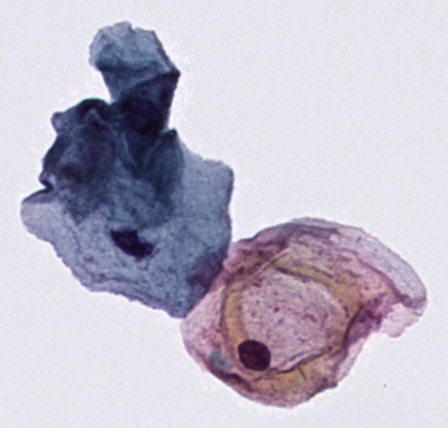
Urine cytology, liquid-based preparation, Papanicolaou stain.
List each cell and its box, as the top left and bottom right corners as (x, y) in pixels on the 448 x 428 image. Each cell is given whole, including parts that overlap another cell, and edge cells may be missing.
1. Superficial squamous epithelial cell: (90, 20), (180, 136)
2. Superficial squamous epithelial cell: (40, 96), (130, 218)
3. Superficial squamous epithelial cell: (20, 130), (234, 320)
4. Superficial squamous epithelial cell: (180, 218), (428, 408)
Cells identified: 4 superficial squamous cells.